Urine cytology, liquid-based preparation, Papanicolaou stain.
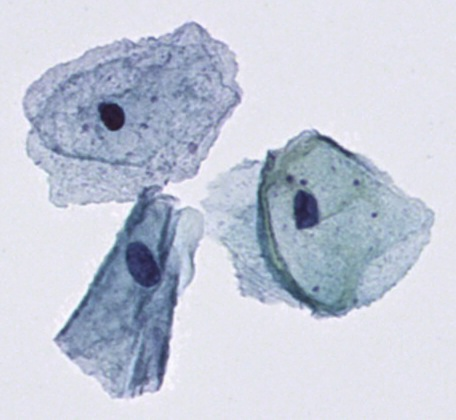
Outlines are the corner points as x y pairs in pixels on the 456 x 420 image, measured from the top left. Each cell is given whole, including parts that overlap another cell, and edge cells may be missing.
- [229 48 211 37 197 23 189 22 164 36 135 42 120 40 108 46 93 48 77 60 52 66 30 84 22 101 24 115 30 123 26 151 31 160 47 173 50 181 50 202 59 208 105 202 130 204 155 194 166 183 194 178 200 170 201 162 217 140 221 127 242 98 242 90 236 83 238 64]: superficial squamous cell
- [308 128 290 140 284 148 270 150 263 162 246 158 217 177 206 192 202 210 209 236 223 245 231 258 238 290 242 295 262 304 285 304 304 308 314 318 342 318 356 308 376 302 400 282 429 243 434 214 427 205 404 194 385 171 367 157 350 152 318 130]: superficial squamous cell
- [160 190 148 190 141 195 120 228 112 250 102 261 87 294 54 338 56 346 78 368 98 379 105 391 114 398 137 398 160 389 170 357 174 310 180 290 194 276 194 254 204 236 204 219 196 208 182 206 175 196]: superficial squamous cell
3 superficial squamous cells.